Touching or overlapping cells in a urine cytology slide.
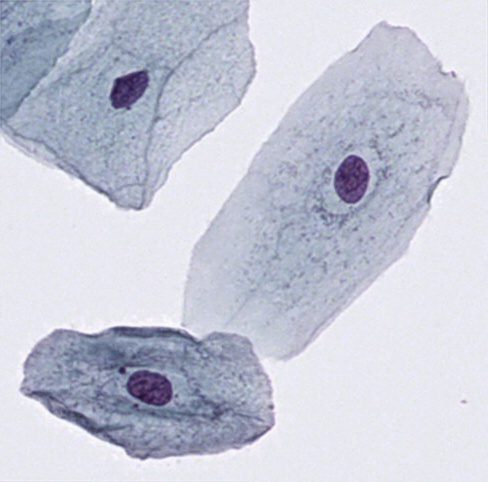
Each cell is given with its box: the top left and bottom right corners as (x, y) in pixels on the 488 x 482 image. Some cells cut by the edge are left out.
Superficial squamous cells: (182, 22), (470, 361); (20, 327), (276, 459)
In this view: 2 superficial squamous cells.